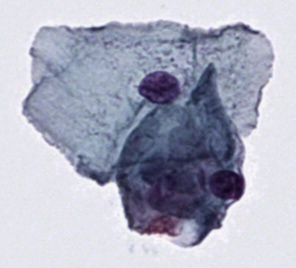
Papanicolaou-stained urine cytology from a healthy person.
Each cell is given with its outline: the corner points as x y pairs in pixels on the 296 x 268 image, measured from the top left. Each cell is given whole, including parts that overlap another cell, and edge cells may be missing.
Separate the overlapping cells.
2 superficial squamous cells.
Superficial squamous epithelial cell at [267 36 240 22 216 28 189 28 168 20 109 22 96 28 46 26 38 31 30 48 32 89 23 102 22 114 49 145 61 150 79 173 100 184 112 182 118 173 128 168 158 159 176 166 192 166 206 160 229 161 237 152 240 138 248 136 258 122 262 89 271 78 274 68 274 51]
Superficial squamous epithelial cell at [210 92 196 94 184 106 156 109 128 136 114 172 114 180 120 192 126 222 134 232 159 234 170 238 178 247 196 248 210 232 219 229 229 207 244 196 244 147 222 105]